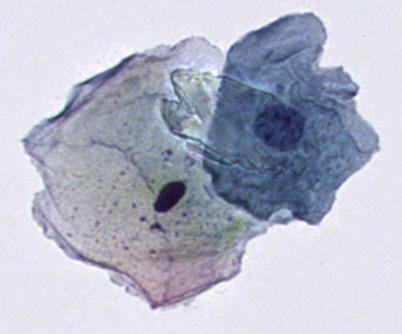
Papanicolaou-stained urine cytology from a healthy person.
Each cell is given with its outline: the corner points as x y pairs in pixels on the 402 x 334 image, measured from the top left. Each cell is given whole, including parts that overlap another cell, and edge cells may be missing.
- [293 13 279 18 263 29 245 34 227 52 225 71 219 80 217 105 205 131 205 163 215 193 227 202 271 225 285 225 293 221 317 225 333 206 337 189 377 153 379 140 372 126 357 113 355 99 359 94 359 87 340 67 325 69 319 66 327 35 321 19 309 13]: superficial squamous epithelial cell
- [202 37 188 37 173 45 161 45 134 53 105 73 75 85 69 92 62 111 35 125 23 141 23 148 38 169 45 185 33 199 33 217 45 237 53 239 72 259 107 270 117 282 141 297 153 309 166 309 185 303 209 287 235 277 241 269 243 251 250 239 263 235 275 223 293 221 293 204 299 196 305 174 297 151 297 115 294 109 277 95 261 91 229 73 217 74 212 66 220 62 221 54]: superficial squamous epithelial cell
2 superficial squamous cells.